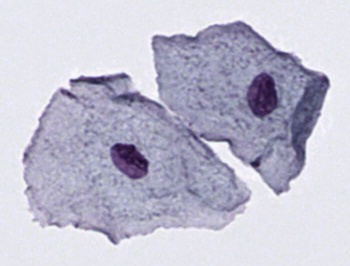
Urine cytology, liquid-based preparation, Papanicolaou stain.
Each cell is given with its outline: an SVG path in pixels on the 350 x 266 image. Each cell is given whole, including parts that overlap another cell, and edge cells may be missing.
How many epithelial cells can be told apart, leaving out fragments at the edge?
2 superficial squamous cells.
- d="M155 35L151 40L157 95L160 100L182 118L193 133L205 141H223L229 144L236 157L259 174L275 193H286L294 178L305 167L306 141L321 113L323 99L329 89L328 77L319 71L303 67L294 54L276 50L243 21L211 25L195 37Z": superficial squamous epithelial cell
- d="M54 94L40 115L39 124L23 155L27 200L36 222L44 227H76L85 231H97L112 242L121 243L130 237L145 235L161 227H201L218 231L240 215L249 203L251 189L235 175L230 166L225 165L210 146L181 119L135 90L127 74L77 77Z": superficial squamous epithelial cell